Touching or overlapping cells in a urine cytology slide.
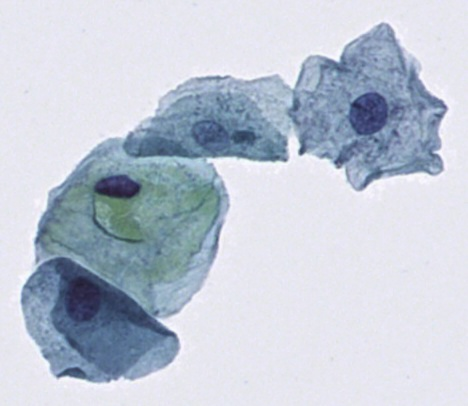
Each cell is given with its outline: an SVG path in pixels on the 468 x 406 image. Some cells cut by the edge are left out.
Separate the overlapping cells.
In this view: 4 superficial squamous cells.
- d="M387 23L379 24L348 44L337 63L320 55H313L304 61L292 101L294 136L299 151L304 155L332 162L345 171L348 183L359 191L382 177L413 173L437 175L442 171L441 159L437 154L442 146L440 123L447 114L448 107L422 84L419 61L403 50L396 39L395 31Z": superficial squamous cell
- d="M124 143L126 153L134 159L240 157L250 161L283 162L288 159V135L294 131L296 124V93L277 75L251 81L227 75L192 77L164 95L158 103L155 115L137 126Z": superficial squamous cell
- d="M154 125L127 139L113 137L104 140L88 153L74 173L51 191L47 209L38 223L34 239L35 256L41 267L55 272L67 293L79 301L96 306L101 317L107 321L169 319L177 314L206 281L218 253V237L224 217L228 213V191L216 167L206 157L181 154Z": superficial squamous cell
- d="M22 289V311L28 333L35 338L53 373L58 377H73L94 383H107L120 377L140 379L166 366L179 351L180 343L177 336L148 315L131 296L105 282L80 263L66 257H56L39 264Z": superficial squamous cell